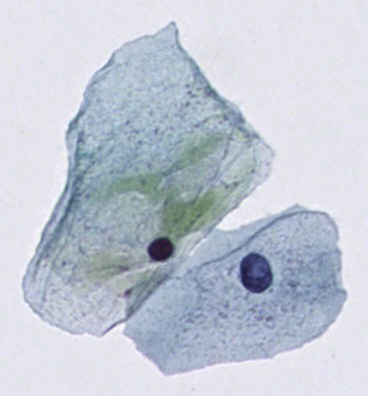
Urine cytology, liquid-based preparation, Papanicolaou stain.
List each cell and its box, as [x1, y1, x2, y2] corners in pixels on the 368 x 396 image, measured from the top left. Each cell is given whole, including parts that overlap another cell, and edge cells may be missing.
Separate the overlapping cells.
2 superficial squamous cells.
Superficial squamous epithelial cell at [22, 24, 274, 336]
Superficial squamous epithelial cell at [124, 206, 348, 376]